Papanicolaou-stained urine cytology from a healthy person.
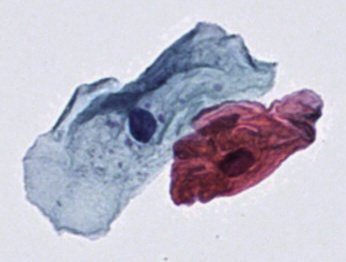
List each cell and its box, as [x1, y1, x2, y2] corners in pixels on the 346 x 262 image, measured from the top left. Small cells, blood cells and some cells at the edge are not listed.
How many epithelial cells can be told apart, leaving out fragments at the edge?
2 superficial squamous cells.
Superficial squamous cells: [23, 23, 277, 239]; [169, 89, 323, 207]